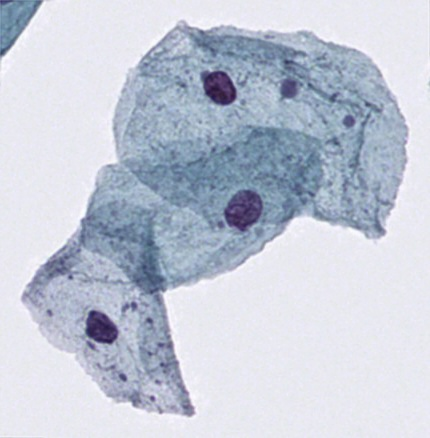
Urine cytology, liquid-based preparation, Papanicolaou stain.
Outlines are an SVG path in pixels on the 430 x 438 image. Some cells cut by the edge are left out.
- d="M131 69L113 116V138L119 161L117 165L171 206L195 213L214 225H246L259 219L286 223L294 217L309 215L325 223L355 229L369 239H381L384 235L385 221L397 199L407 165L405 145L409 129L382 73L365 53L322 41L310 31H249L232 25L195 29L182 21Z": superficial squamous epithelial cell
- d="M322 144L318 138L304 132L255 126L208 134L188 143L163 146L135 159L109 165L98 174L92 202L82 216V243L86 248L112 258L149 292H167L188 288L199 282H209L242 267L289 229L294 218L311 201L326 177Z": superficial squamous epithelial cell
- d="M107 197L92 206L77 221L64 246L51 256L26 285L22 303L49 342L73 354L104 394L118 402L132 404L141 411L192 416L193 401L175 354L164 308V287L156 262L155 213L150 207L117 196Z": superficial squamous epithelial cell
Cells identified: 3 superficial squamous cells.